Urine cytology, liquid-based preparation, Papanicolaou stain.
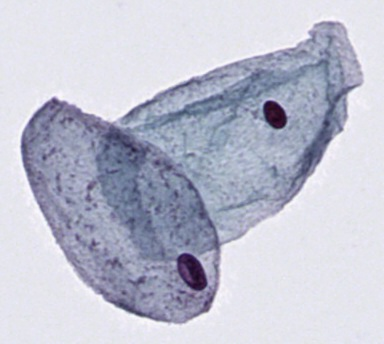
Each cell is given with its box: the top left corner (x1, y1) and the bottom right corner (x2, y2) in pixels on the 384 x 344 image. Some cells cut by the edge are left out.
- x1=96, y1=20, x2=362, y2=258: superficial squamous cell
- x1=22, y1=98, x2=222, y2=324: superficial squamous cell
2 superficial squamous cells.